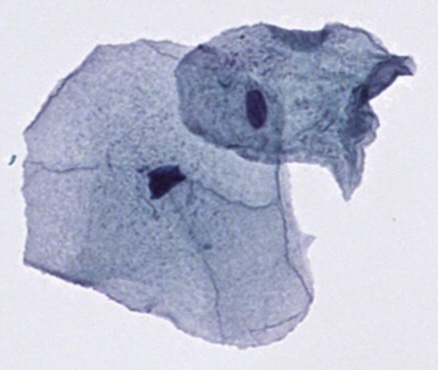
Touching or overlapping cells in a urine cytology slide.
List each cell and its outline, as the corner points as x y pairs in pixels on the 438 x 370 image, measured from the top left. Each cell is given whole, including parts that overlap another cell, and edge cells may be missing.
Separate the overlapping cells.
Cells identified: 2 superficial squamous cells.
1. Superficial squamous cell: [415 63 407 57 396 57 388 52 377 37 365 29 350 27 337 21 328 23 318 31 286 31 268 23 233 27 219 33 214 39 193 47 182 57 175 69 179 116 188 130 209 145 235 152 255 163 322 165 334 174 341 195 349 199 357 191 363 177 365 149 373 143 379 129 379 117 369 102 396 78 413 72]
2. Superficial squamous cell: [97 47 76 70 56 85 23 135 29 149 23 168 23 195 27 205 27 242 23 263 75 285 90 287 127 309 165 317 180 330 205 341 250 349 263 347 288 336 307 317 315 286 313 271 307 259 307 247 313 237 301 231 291 205 291 174 284 165 282 109 244 68 229 60 212 43 187 49 175 41 137 39 123 45]